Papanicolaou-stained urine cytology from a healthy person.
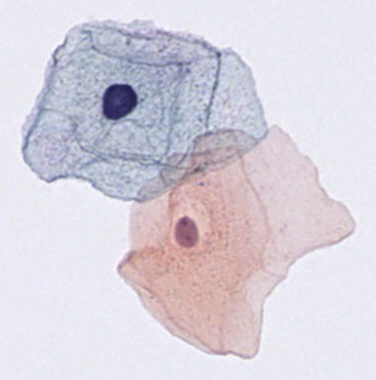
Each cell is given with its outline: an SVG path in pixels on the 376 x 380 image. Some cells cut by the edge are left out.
1. Superficial squamous epithelial cell: d="M22 156L33 173L45 182L74 178L89 182L115 200L150 202L186 180L236 163L266 136L268 127L257 96L254 76L243 59L228 48L218 49L188 32H166L147 20H135L125 25L110 20L84 22L72 28L51 56L46 68L44 87L23 124Z"
2. Superficial squamous epithelial cell: d="M278 126H270L261 134L242 128H216L202 134L187 153L165 161L141 185L130 207V245L128 252L118 262V273L134 290L154 320L176 338L206 354L252 360L262 340L264 301L288 276L292 264L312 250L338 244L352 235L356 229V222L345 205L330 198L321 186L315 164L298 150L293 139Z"
2 superficial squamous cells.